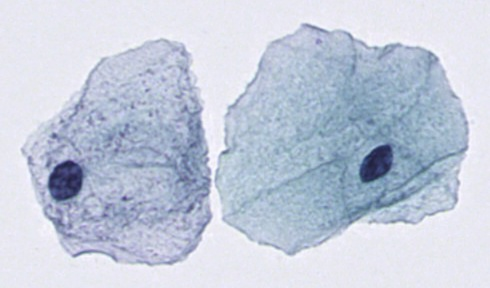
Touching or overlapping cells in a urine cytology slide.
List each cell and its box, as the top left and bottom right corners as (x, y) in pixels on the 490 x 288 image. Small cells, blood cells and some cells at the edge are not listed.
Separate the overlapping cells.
In this view: 2 superficial squamous cells.
1. Superficial squamous cell: (215, 24), (469, 254)
2. Superficial squamous cell: (23, 38), (213, 266)